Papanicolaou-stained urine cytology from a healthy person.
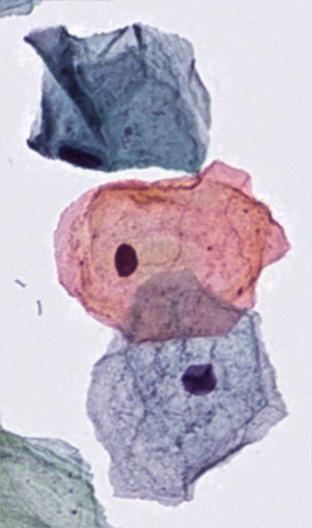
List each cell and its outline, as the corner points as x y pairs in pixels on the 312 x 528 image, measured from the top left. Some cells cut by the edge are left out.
- [192 44 180 36 166 34 140 23 86 38 78 38 62 26 30 30 26 41 41 56 46 72 42 81 40 115 30 130 29 146 34 152 47 158 63 161 77 168 102 172 120 172 130 168 162 168 185 174 200 172 205 165 208 152 212 103 194 68]: superficial squamous cell
- [244 171 224 162 216 162 200 174 170 176 153 182 132 178 118 180 84 192 62 211 54 231 54 258 60 286 80 302 92 318 113 327 129 342 216 338 229 333 255 305 256 282 262 268 277 262 290 252 290 240 267 205 253 196 252 182]: superficial squamous cell
- [166 270 152 275 135 290 130 305 120 320 117 335 102 358 92 366 90 386 86 394 86 412 97 440 107 449 112 459 108 477 115 494 125 500 154 500 165 506 180 506 193 498 194 484 201 475 216 466 229 463 242 448 264 438 272 426 288 414 288 408 279 394 276 370 264 348 262 318 259 313 240 310 216 294 192 271]: superficial squamous cell
Cells identified: 3 superficial squamous cells.